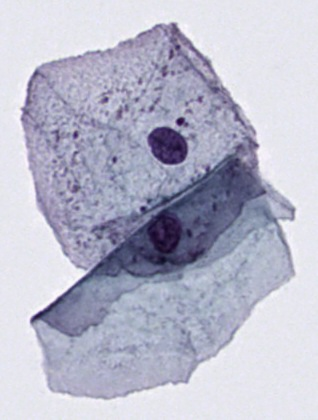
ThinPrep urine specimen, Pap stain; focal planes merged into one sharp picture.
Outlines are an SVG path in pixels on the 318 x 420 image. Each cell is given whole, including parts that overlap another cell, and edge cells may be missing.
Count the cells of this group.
In this view: 2 superficial squamous cells.
1. Superficial squamous epithelial cell: d="M173 24H158L109 50L89 52L42 64L27 84L21 125L25 134L27 164L35 184L37 208L53 228L68 259L81 270L106 274L126 272L147 280H170L183 268L209 264L225 255L233 245L235 230L249 204L263 201L268 218H276L267 197L269 189L257 172V135L251 122L236 105L211 63Z"
2. Superficial squamous epithelial cell: d="M254 163L243 158H232L223 163L183 198L159 210L77 284L31 318V327L35 330L43 352V368L51 391L82 398H120L165 384H182L191 377L202 361L210 359L226 347L259 301L294 279L295 264L289 242L271 211L267 189L259 178Z"